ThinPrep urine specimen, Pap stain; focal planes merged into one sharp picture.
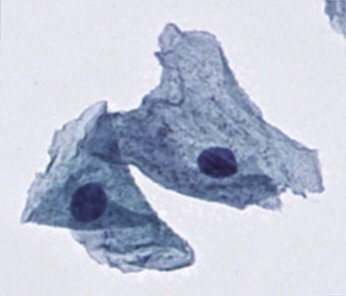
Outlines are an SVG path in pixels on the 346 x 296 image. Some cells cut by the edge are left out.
- d="M85 138L88 149L107 162L131 164L169 190L227 204L239 210L251 206L279 210L281 196L285 192L302 196L323 192V178L317 152L300 145L263 120L259 108L251 102L232 74L217 39L211 32L203 30L183 32L176 26H167L161 35V46L157 53L163 68L158 87L145 97L137 110L105 114L94 121Z": superficial squamous epithelial cell
- d="M57 129L50 147L48 166L44 173H37L29 188L23 223L67 229L73 241L91 259L111 265L119 273L138 272L142 269L167 272L192 266L196 260L194 249L150 208L130 176L119 149L117 136L107 118L105 101L96 102L76 120Z": superficial squamous epithelial cell
In this view: 2 superficial squamous cells.